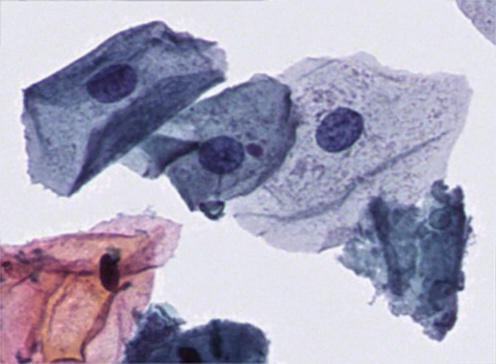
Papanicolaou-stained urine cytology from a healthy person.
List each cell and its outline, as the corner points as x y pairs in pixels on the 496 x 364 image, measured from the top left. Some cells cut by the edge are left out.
1. Superficial squamous epithelial cell: [222 48 212 40 197 38 187 32 172 31 164 22 148 22 116 33 90 54 28 87 24 92 22 123 30 180 57 194 70 196 110 165 122 162 156 130 188 108 202 92 224 79 226 58]
2. Superficial squamous epithelial cell: [468 80 446 72 416 74 405 70 392 70 380 66 374 57 365 52 345 58 307 58 296 63 279 75 270 89 267 98 268 121 264 134 252 145 246 161 233 178 228 198 232 216 244 229 282 250 323 252 374 229 390 210 416 205 432 185 444 178 449 155 464 128 472 98]
3. Superficial squamous epithelial cell: [288 86 272 76 254 74 244 84 231 86 201 99 196 99 193 85 162 86 121 118 121 123 138 128 141 136 120 160 148 180 166 175 186 206 192 210 199 210 212 198 230 202 248 196 277 173 292 149 296 138 296 112]
In this view: 3 superficial squamous cells.